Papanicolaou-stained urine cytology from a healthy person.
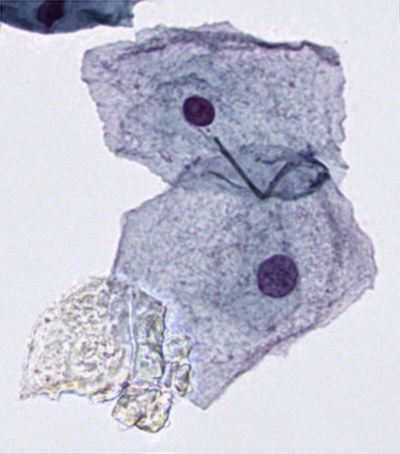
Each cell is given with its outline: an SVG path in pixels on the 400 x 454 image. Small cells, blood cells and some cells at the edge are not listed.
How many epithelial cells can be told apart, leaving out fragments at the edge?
2 superficial squamous cells.
Superficial squamous epithelial cell at d="M84 53L82 78L89 87L98 116L104 125V141L107 148L120 159L143 164L172 187L195 193L243 189L262 199L293 201L326 185L340 183L348 172V165L340 151L346 136V79L340 55L330 47L310 41H264L244 34L223 21L192 29L155 25L140 29L132 41L110 42Z"
Superficial squamous epithelial cell at d="M318 158L269 145L250 147L231 157L214 155L192 165L165 192L122 215L120 240L112 265V276L144 289L164 304L166 333L162 350L166 359L175 366L174 386L179 395L188 397L200 409L210 407L226 393L235 380L256 367L266 356L283 357L297 340L343 314L376 281L378 270L372 242L356 224L354 210L339 191L330 169Z"